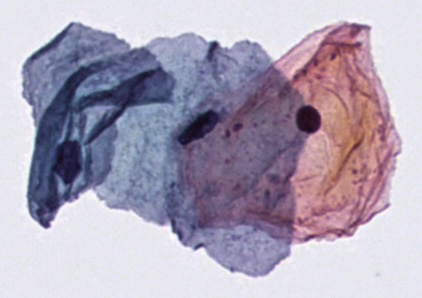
ThinPrep urine specimen, Pap stain; focal planes merged into one sharp picture.
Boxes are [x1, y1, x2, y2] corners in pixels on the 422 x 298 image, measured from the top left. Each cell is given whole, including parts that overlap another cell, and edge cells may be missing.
Superficial squamous cells: [20, 28, 177, 228]; [60, 33, 303, 247]; [169, 21, 402, 251]
In this view: 3 superficial squamous cells.